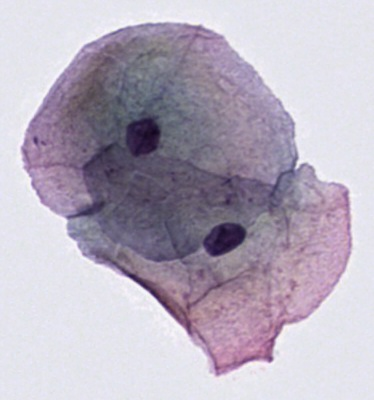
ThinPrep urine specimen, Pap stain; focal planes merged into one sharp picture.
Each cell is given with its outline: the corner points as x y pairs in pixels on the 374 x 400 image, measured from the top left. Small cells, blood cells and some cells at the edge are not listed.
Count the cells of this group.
In this view: 2 superficial squamous cells.
Superficial squamous cell at [85 44 52 86 29 122 24 136 21 160 42 203 58 215 71 220 82 216 96 217 118 243 149 260 170 262 195 252 206 252 215 256 233 252 257 221 278 211 283 192 297 166 295 126 279 98 270 91 259 74 236 55 222 36 202 26 178 22 141 24 116 30]
Superficial squamous cell at [99 154 87 170 91 206 67 222 67 233 77 242 83 256 132 279 156 298 183 326 194 345 202 350 207 358 209 372 214 376 233 372 247 362 271 361 275 356 276 338 282 328 309 318 334 291 343 276 353 247 349 190 338 182 321 182 310 164 303 164 285 174 271 186 250 178 215 175 155 154 133 154 119 148 105 150]